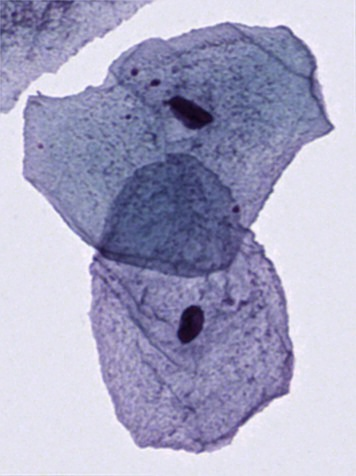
Papanicolaou-stained urine cytology from a healthy person.
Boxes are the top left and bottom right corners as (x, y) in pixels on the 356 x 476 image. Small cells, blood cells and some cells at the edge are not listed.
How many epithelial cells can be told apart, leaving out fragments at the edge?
In this view: 2 superficial squamous cells.
Superficial squamous cells: (22, 22), (334, 278); (88, 154), (294, 452)